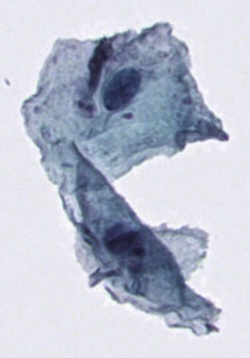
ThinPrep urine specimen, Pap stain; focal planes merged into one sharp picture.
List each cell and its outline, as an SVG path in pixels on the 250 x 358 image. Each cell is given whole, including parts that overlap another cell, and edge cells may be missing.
1. Superficial squamous epithelial cell: d="M170 24L157 23L141 31H124L99 39H59L40 72L35 95L23 103L21 109L27 135L40 149L41 163L51 181L57 185L72 183L77 187H99L107 179H117L131 168L157 155L171 157L191 143L208 139H229V133L223 129L219 117L203 103L199 87L191 75V55L186 45L174 37Z"
2. Superficial squamous epithelial cell: d="M51 151L47 156L46 165L54 170L52 179L59 186L64 209L73 223L75 257L85 271L87 285L100 287L117 303L130 304L159 316L172 329H188L196 335L217 333L220 309L213 301L192 290L187 282L207 257L209 237L205 231L197 227H149L108 184L103 173L92 162L83 158L76 148L65 145Z"
Cells identified: 2 superficial squamous cells.